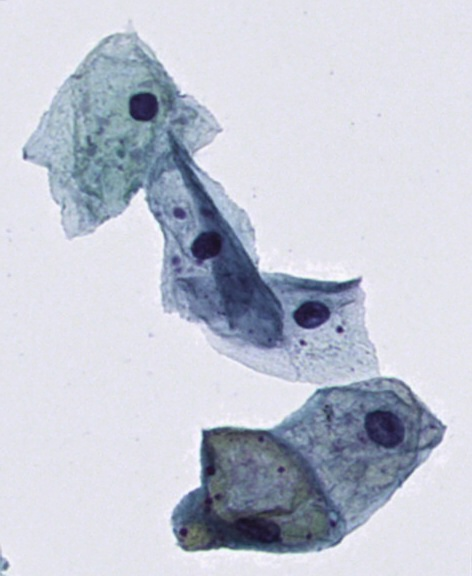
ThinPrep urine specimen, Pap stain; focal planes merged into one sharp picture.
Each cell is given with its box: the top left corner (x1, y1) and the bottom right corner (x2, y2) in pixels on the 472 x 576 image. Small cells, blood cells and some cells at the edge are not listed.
Superficial squamous cells: x1=22, y1=30, x2=220, y2=238; x1=144, y1=113, x2=286, y2=372; x1=203, y1=254, x2=378, y2=387; x1=271, y1=376, x2=446, y2=533; x1=171, y1=426, x2=348, y2=554
In this view: 5 superficial squamous cells.